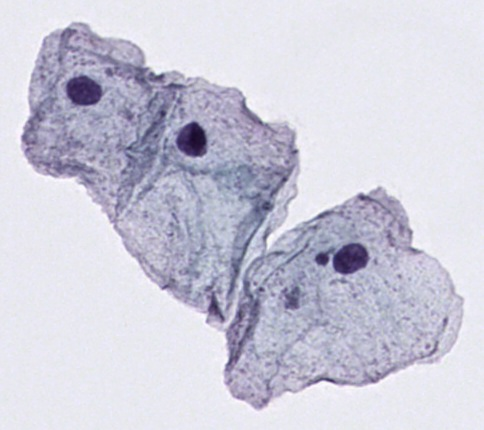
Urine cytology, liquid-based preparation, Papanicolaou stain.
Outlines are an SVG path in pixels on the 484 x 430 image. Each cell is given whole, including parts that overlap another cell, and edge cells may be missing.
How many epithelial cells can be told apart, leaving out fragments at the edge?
Cells identified: 3 superficial squamous cells.
Superficial squamous epithelial cell at d="M77 21L61 31H54L42 42L28 87L30 118L20 137V146L36 171L46 177L75 179L80 182L109 217L116 219L137 189L160 165L166 144L167 122L183 77L175 71L162 75L154 73L146 66L142 49L133 42L100 37L90 26Z"
Superficial squamous epithelial cell at d="M171 74L165 77L160 91L154 95L145 124L124 155L122 192L118 205L110 212V218L125 247L138 259L140 267L154 283L185 305L225 323L227 316L239 305L244 292L245 265L265 254V230L284 221L287 205L298 195L296 175L300 159L296 149V137L293 128L284 121L265 123L246 107L241 91L232 87H220L201 77Z"
Superficial squamous epithelial cell at d="M383 188L352 196L310 221L286 229L276 237L266 253L253 259L246 267L236 314L226 330L228 362L224 367V383L232 396L246 401L250 407L264 409L281 394L302 391L316 381L366 387L416 363H438L453 347L462 327L464 301L454 290V283L443 266L412 246V231L405 209Z"